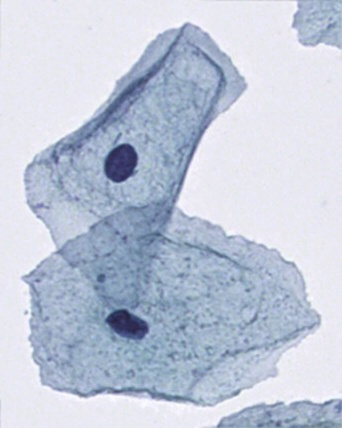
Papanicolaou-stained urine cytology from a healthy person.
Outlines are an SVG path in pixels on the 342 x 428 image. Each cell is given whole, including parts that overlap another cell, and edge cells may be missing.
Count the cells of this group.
2 superficial squamous cells.
Superficial squamous cell at d="M193 24L167 30L156 37L140 61L116 84L108 100L91 120L77 131L39 152L23 172L25 200L46 224L60 254L88 279L106 303L117 308L127 307L141 293L151 258L159 248L164 230L174 214L175 202L181 194L187 169L204 132L223 110L238 99L247 85L219 46Z"
Superficial squamous cell at d="M25 276L31 299V352L39 366V377L46 386L81 398L113 394L212 408L263 380L275 377L282 354L300 343L305 336L318 330L321 324V316L310 306L305 282L295 264L276 250L251 242L243 236H231L222 227L208 220L187 216L166 202L133 206L113 213L44 259Z"